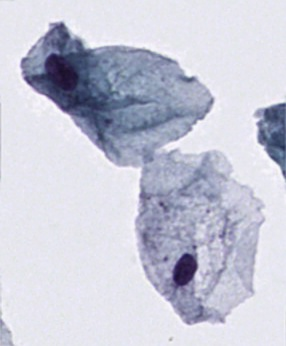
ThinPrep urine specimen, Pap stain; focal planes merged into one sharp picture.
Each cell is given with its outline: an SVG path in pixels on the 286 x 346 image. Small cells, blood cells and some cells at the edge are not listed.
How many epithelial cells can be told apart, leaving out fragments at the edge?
In this view: 2 superficial squamous cells.
- d="M22 61L21 72L30 87L52 99L60 109L66 111L82 132L101 148L113 167L137 169L153 162L160 148L189 136L194 126L215 104V98L198 78H186L180 65L170 57L135 46L86 49L78 38L67 33L63 24L50 28Z": superficial squamous cell
- d="M166 149L152 158L141 173L139 212L135 221L139 259L154 288L174 306L185 323H221L239 303L251 299L255 293V257L259 231L265 219L264 206L248 186L233 178L231 166L222 152L206 151L190 155L177 149Z": superficial squamous cell